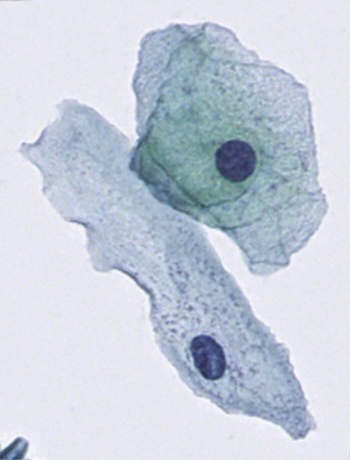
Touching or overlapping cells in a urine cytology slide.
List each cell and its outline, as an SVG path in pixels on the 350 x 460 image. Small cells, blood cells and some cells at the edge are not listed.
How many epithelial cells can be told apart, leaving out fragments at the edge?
Cells identified: 2 superficial squamous cells.
Superficial squamous cell at d="M153 30L144 36L139 45V61L133 78L139 140L131 156L132 169L159 201L231 238L244 256L246 266L255 275L269 276L284 269L292 255L307 244L327 214V202L319 186L317 148L307 89L285 70L257 57L241 44L234 33L212 22L192 26L172 24L163 30Z"
Superficial squamous cell at d="M63 101L57 107L58 119L44 126L34 141L23 142L21 155L31 160L41 171L44 194L66 221L84 226L92 254L93 269L102 272L110 268H120L134 277L144 292L150 313L148 324L155 344L175 367L190 392L210 400L222 413L246 414L268 420L285 429L293 438H301L308 430L314 429V420L307 411V402L291 367L289 350L278 343L271 328L257 318L234 278L220 262L202 223L184 196L102 112L90 107L84 100Z"